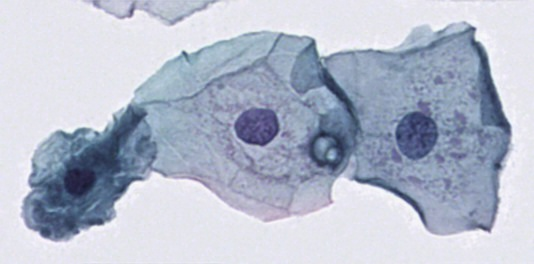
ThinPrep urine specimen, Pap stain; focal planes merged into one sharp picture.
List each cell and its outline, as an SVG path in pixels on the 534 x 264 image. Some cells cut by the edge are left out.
- d="M467 22H455L437 32L422 26L399 48L392 50H344L329 54L320 60L314 77L315 83L325 88L333 99L331 108L321 118L319 138L335 160L339 172L352 181L384 188L397 194L416 209L429 232L440 236L471 230L490 231L499 211L501 172L511 154V127L491 78L487 51L477 42L475 28Z": superficial squamous cell
- d="M169 61L139 86L127 108V115L133 122V157L149 171L167 178H192L235 210L251 214L263 222H276L281 218L308 214L331 203L333 183L349 164L359 124L350 104L323 70L313 39L281 32H254L210 45L203 50L181 54Z": superficial squamous cell
- d="M139 111L130 106L119 111L102 134L89 128L74 132L57 130L33 154V166L29 175L31 191L21 208L23 222L28 228L54 242H66L87 228L108 224L114 220L119 198L135 180H145L151 176L155 140L145 130Z": superficial squamous cell
In this view: 3 superficial squamous cells.